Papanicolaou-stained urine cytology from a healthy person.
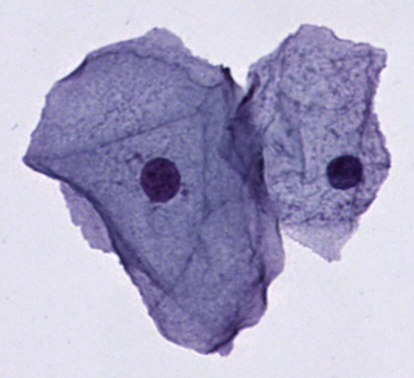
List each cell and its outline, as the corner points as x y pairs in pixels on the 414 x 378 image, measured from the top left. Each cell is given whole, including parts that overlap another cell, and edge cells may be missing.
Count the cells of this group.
In this view: 2 superficial squamous cells.
Superficial squamous epithelial cell at [305 23 276 50 252 65 245 82 247 91 223 127 219 149 234 172 241 177 258 206 274 219 286 239 301 243 327 261 339 261 345 244 359 226 363 213 371 207 391 167 391 156 373 105 381 71 387 63 387 53 367 43 339 38 328 27]
Superficial squamous epithelial cell at [158 27 145 36 95 49 71 75 53 86 47 95 43 117 34 131 23 163 32 170 59 181 72 222 81 229 93 247 109 250 118 255 128 277 137 285 145 308 161 335 176 345 183 345 199 353 229 355 233 349 235 335 244 328 254 326 265 315 267 287 285 266 283 242 278 229 279 209 271 197 265 178 265 131 253 103 230 70 223 65 215 65 194 56 177 35]